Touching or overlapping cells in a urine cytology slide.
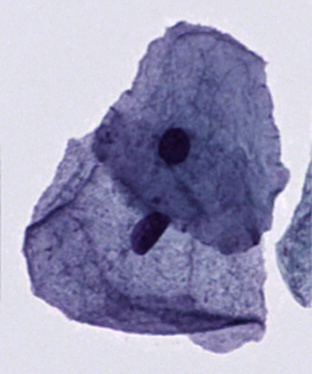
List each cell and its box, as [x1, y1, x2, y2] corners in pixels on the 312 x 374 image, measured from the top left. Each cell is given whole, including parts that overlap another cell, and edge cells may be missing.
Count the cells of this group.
2 superficial squamous cells.
Superficial squamous cells: [88, 23, 290, 253]; [22, 111, 268, 353]